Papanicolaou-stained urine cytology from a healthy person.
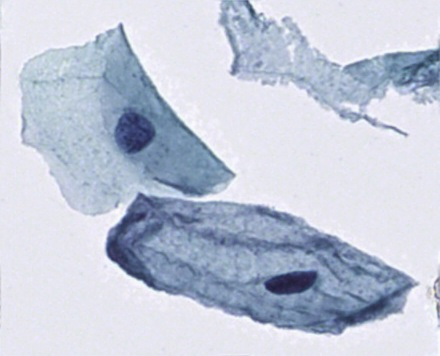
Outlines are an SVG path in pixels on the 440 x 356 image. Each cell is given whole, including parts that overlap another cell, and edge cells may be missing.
Superficial squamous epithelial cell at d="M27 62L20 73L22 142L43 156L63 196L74 210L91 216H101L130 201L142 188L155 196L178 194L192 200L206 198L222 191L233 180L234 172L164 102L140 66L120 25L106 30L83 46L46 50Z"
Superficial squamous epithelial cell at d="M106 238L108 258L124 272L155 290L186 296L208 308H217L233 316H246L254 322L286 330L338 336L354 326L376 322L400 313L408 294L416 288L413 277L390 268L340 238L318 231L297 216L258 204H238L224 200L188 202L181 198H156L141 194L131 204L124 218L110 228Z"
In this view: 2 superficial squamous cells.